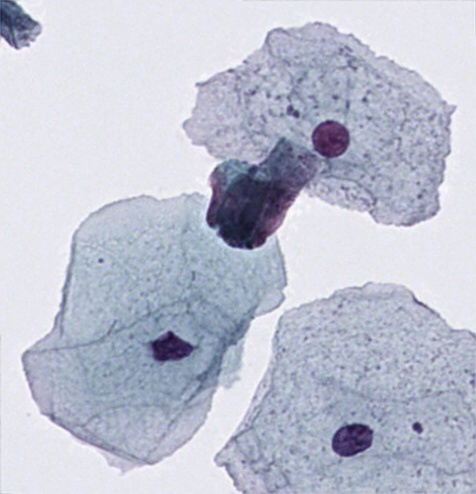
Papanicolaou-stained urine cytology from a healthy person.
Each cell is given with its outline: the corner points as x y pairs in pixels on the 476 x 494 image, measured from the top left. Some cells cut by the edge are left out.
Superficial squamous cell at [198 86 196 106 184 122 185 133 193 143 202 145 223 164 252 170 281 203 289 205 305 191 316 199 337 207 364 211 384 225 402 227 422 223 440 211 439 188 444 180 446 160 451 147 450 121 454 106 446 103 438 91 416 72 405 69 390 59 375 56 356 38 343 35 327 23 313 21 300 27 278 27 267 35 258 51 238 67 222 71 202 81]
Superficial squamous cell at [307 147 286 139 276 143 255 167 245 161 230 159 221 162 210 173 208 182 212 198 206 211 206 222 224 243 238 249 256 249 265 244 279 229 289 207 318 169 317 156]
Superficial squamous cell at [198 193 169 199 148 195 120 199 86 218 72 235 70 262 66 269 62 301 54 318 52 331 34 343 22 356 22 367 32 397 43 414 72 433 78 441 98 447 112 467 122 471 160 462 182 447 203 426 217 388 220 385 234 384 240 376 244 337 252 320 258 315 274 310 284 298 288 277 282 249 275 238 267 232 248 227 220 213]
3 superficial squamous cells.